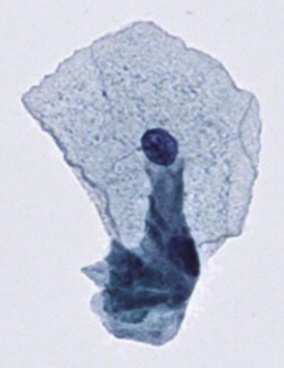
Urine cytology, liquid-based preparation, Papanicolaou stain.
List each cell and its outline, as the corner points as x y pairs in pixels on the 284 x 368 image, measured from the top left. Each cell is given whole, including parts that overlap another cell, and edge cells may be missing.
- [143 20 107 34 88 48 82 48 66 58 53 73 25 93 22 104 61 150 67 165 72 168 94 202 102 224 115 246 129 250 136 248 141 255 168 264 189 278 196 278 200 257 212 255 228 239 242 234 252 199 252 187 258 175 262 128 260 108 253 93 234 86 230 74 218 61 200 50 188 47 178 36 171 35 153 22]: superficial squamous cell
- [171 155 158 155 144 166 152 188 146 199 146 226 137 248 128 249 120 241 112 239 112 252 108 258 79 271 89 276 98 288 90 308 102 326 117 340 152 348 169 344 177 338 183 311 192 295 201 268 196 238 184 213 184 161]: superficial squamous cell
Cells identified: 2 superficial squamous cells.